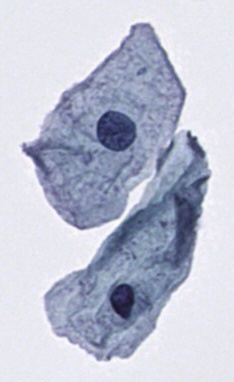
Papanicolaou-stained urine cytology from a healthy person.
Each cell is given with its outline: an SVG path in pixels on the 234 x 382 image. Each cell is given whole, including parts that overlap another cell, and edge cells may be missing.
- d="M148 23L133 25L129 35L85 81L68 88L56 107L45 117L39 137L21 147L35 163L37 178L49 205L62 216L63 221L79 229H93L123 215L130 190L153 175L167 153L177 129L179 114L185 101V90L156 31Z": superficial squamous epithelial cell
- d="M192 131L183 129L175 134L160 157L155 176L139 204L105 238L90 265L60 278L43 299L54 333L85 349L97 361L131 357L154 329L170 297L191 272L193 253L199 239L203 202L209 189L207 155Z": superficial squamous epithelial cell
In this view: 2 superficial squamous cells.